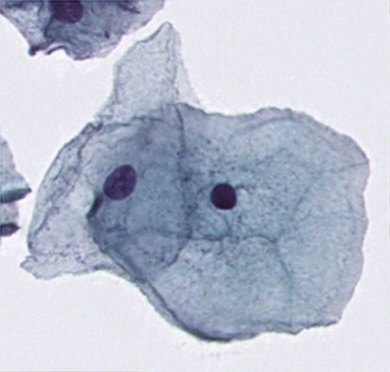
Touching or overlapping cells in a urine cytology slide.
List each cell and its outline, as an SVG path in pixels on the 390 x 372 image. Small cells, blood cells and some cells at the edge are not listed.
- d="M172 25L164 24L146 39L135 43L117 62L110 98L96 119L65 144L45 174L37 192L33 219L27 231L29 256L24 259L22 266L26 272L48 280L65 274L80 276L99 270H109L123 276L136 270H157L174 260L193 236L198 223L210 212L218 180L202 160L195 144L193 133L201 112L195 104L193 90L181 59L179 34Z": superficial squamous cell
- d="M116 130L98 161L97 197L89 212V233L95 244L112 258L117 272L133 282L168 323L201 341L228 344L249 340L265 332L294 335L305 328L331 326L339 322L363 270V238L367 229L363 191L369 178V162L353 140L331 130L310 115L289 108H261L252 114L228 116L209 114L199 110L195 104H179L163 112L149 114Z": superficial squamous cell
In this view: 2 superficial squamous cells.